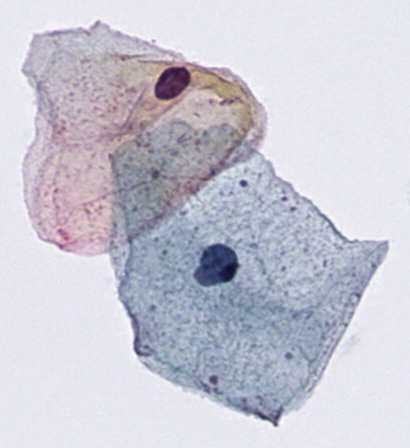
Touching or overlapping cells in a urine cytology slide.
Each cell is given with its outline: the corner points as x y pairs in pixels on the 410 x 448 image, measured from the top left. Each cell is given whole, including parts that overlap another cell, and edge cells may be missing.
Superficial squamous cell at [240 77 227 68 205 68 195 65 173 50 159 48 147 40 115 32 105 22 95 22 89 30 69 28 35 34 23 62 23 73 35 90 37 107 35 137 23 159 23 196 37 236 48 244 73 254 100 256 124 246 131 238 152 230 179 210 187 198 209 180 255 155 265 140 267 116 265 108 257 102]
Superficial squamous cell at [166 118 121 147 113 164 115 186 111 199 113 214 109 254 117 280 119 300 127 310 133 327 135 354 145 368 183 390 201 394 239 413 277 424 288 413 299 410 311 398 370 279 385 260 389 244 384 240 345 238 316 205 296 193 294 187 277 176 271 163 259 154 253 144 228 127 215 126 198 130 177 118]
Cells identified: 2 superficial squamous cells.